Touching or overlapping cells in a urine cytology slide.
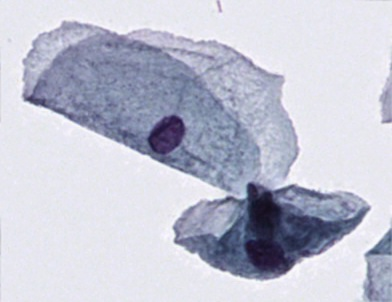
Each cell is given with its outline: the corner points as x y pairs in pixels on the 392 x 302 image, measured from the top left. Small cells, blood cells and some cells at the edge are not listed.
1. Superficial squamous epithelial cell: [39 36 24 59 22 95 25 102 51 109 102 136 149 155 172 169 202 179 230 194 242 195 253 203 268 205 273 191 286 183 291 165 298 155 298 139 290 117 282 106 284 77 280 74 262 70 248 57 211 39 178 37 165 31 140 29 116 35 100 27 69 21 56 31]
2. Superficial squamous epithelial cell: [174 240 214 269 237 277 271 281 287 274 306 257 324 253 342 237 350 235 359 227 370 206 352 193 344 191 319 193 292 185 272 192 264 185 255 183 247 191 244 201 234 197 204 199 188 208 174 224]
2 superficial squamous cells.